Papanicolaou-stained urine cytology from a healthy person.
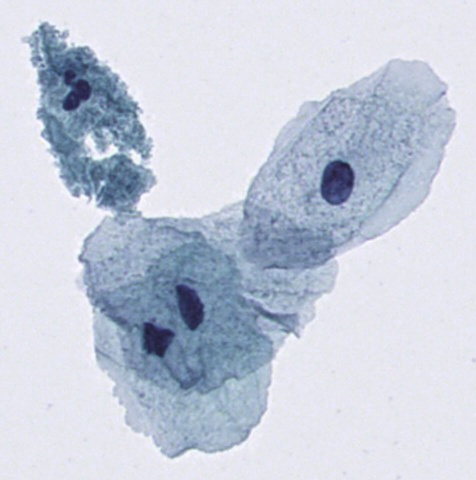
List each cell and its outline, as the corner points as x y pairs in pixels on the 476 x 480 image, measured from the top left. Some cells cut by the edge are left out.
1. Superficial squamous cell: [426 63 419 60 393 60 364 80 347 88 340 88 321 102 305 103 297 117 283 127 276 138 270 158 255 174 242 204 242 252 248 261 260 268 280 272 320 268 332 261 336 254 388 231 425 201 433 178 442 164 446 142 456 124 454 110 446 99 446 86]
2. Superficial squamous cell: [329 231 304 230 295 226 267 196 258 192 244 194 214 212 193 217 141 217 129 207 121 205 114 209 114 213 97 222 81 245 80 254 84 263 80 270 80 284 94 302 109 310 116 318 121 342 134 370 155 379 165 390 172 392 195 388 215 389 240 382 263 370 289 334 294 340 302 337 303 331 314 318 315 302 331 291 338 276 339 265 333 261]
3. Superficial squamous cell: [203 240 184 242 156 255 143 278 120 286 98 288 91 294 89 302 94 357 99 371 114 383 116 398 123 405 124 415 133 432 162 448 170 458 186 452 219 453 240 447 260 417 270 391 274 342 258 329 256 312 244 297 236 265]
Cells identified: 3 superficial squamous cells.